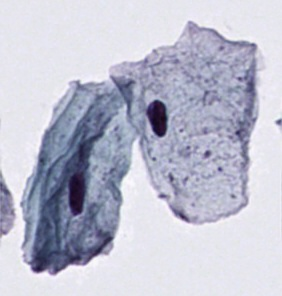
Urine cytology, liquid-based preparation, Papanicolaou stain.
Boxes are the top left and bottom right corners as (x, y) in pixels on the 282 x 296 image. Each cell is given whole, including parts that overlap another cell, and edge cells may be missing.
1. Superficial squamous epithelial cell: (109, 22), (264, 224)
2. Superficial squamous epithelial cell: (21, 80), (143, 274)
In this view: 2 superficial squamous cells.